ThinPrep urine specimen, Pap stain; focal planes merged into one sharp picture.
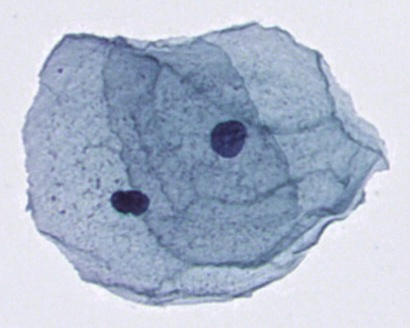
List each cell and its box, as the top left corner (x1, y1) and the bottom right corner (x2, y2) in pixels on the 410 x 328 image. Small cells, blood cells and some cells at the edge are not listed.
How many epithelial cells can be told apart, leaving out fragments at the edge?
2 superficial squamous cells.
1. Superficial squamous epithelial cell: x1=101, y1=23, x2=391, y2=271
2. Superficial squamous epithelial cell: x1=23, y1=34, x2=322, y2=306